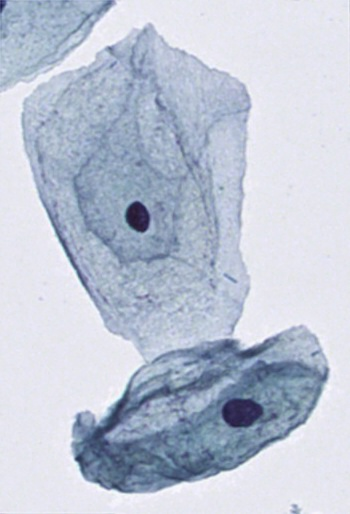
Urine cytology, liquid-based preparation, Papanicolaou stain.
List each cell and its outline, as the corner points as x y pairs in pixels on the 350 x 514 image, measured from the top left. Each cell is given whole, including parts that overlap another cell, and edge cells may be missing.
Superficial squamous epithelial cell at [143 25 117 44 99 51 91 64 75 71 60 73 33 91 23 105 23 141 31 162 35 185 56 236 83 287 103 316 107 329 133 342 147 363 191 367 213 360 223 345 235 341 233 332 251 286 239 253 247 119 251 99 244 84 223 71 208 68 197 57 171 47 161 39 154 26]
Superficial squamous epithelial cell at [320 342 305 325 295 325 245 349 235 339 162 354 155 361 142 366 131 377 124 395 108 408 100 420 95 420 90 411 84 411 76 417 71 453 79 465 79 471 87 481 105 489 121 493 154 493 171 485 206 479 221 471 239 467 261 450 283 441 310 417 329 378 328 361]
2 superficial squamous cells.